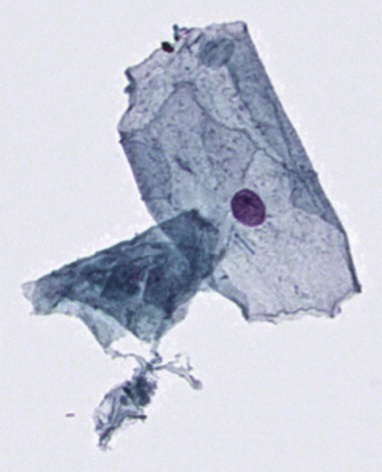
ThinPrep urine specimen, Pap stain; focal planes merged into one sharp picture.
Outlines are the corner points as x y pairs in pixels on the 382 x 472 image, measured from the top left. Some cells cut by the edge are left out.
1. Superficial squamous epithelial cell: [184 30 177 43 157 48 150 57 129 69 125 75 129 81 129 109 117 128 142 200 150 215 191 268 210 288 238 305 247 322 278 324 299 316 334 318 339 314 340 304 344 300 361 292 347 234 323 194 311 160 287 120 251 41 249 26 241 20 209 24 201 30]
2. Superficial squamous epithelial cell: [225 238 216 225 199 213 184 212 160 222 133 240 120 242 109 249 65 265 35 282 28 282 23 286 23 294 32 302 35 313 41 316 74 316 109 350 114 341 128 332 144 344 154 347 168 331 185 320 193 296 201 289 215 264 221 260]
2 superficial squamous cells.